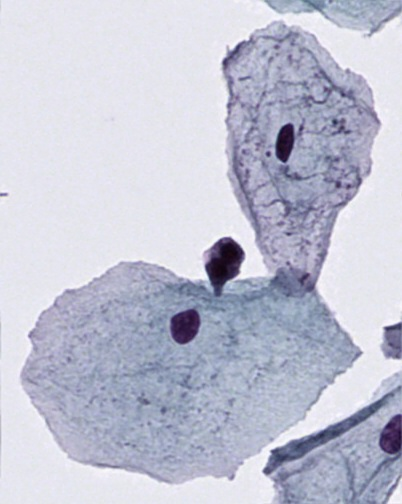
Papanicolaou-stained urine cytology from a healthy person.
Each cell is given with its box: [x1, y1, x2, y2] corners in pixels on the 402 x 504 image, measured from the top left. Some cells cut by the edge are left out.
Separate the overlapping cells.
In this view: 3 superficial squamous cells and 1 urothelial cell.
Superficial squamous cell at [221, 22, 381, 298]
Urothelial cell at [203, 238, 245, 290]
Superficial squamous cell at [21, 237, 361, 484]
Superficial squamous cell at [265, 374, 401, 504]